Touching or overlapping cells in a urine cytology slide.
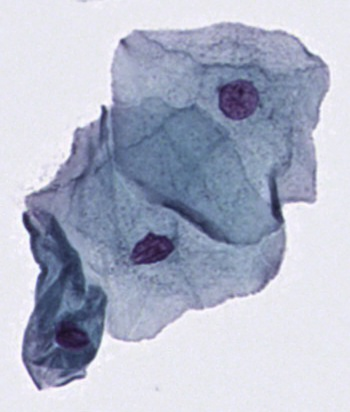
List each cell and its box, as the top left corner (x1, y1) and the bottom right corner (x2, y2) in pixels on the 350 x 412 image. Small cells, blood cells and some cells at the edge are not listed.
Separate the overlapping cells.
3 superficial squamous cells.
1. Superficial squamous epithelial cell: x1=109, y1=22, x2=329, y2=244
2. Superficial squamous epithelial cell: x1=23, y1=98, x2=287, y2=342
3. Superficial squamous epithelial cell: x1=23, y1=240, x2=107, y2=389